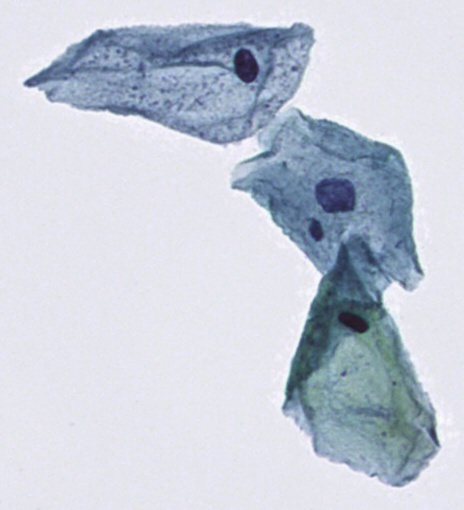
Urine cytology, liquid-based preparation, Papanicolaou stain.
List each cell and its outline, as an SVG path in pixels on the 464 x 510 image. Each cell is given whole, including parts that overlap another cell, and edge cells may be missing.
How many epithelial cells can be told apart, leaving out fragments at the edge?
3 superficial squamous cells.
- d="M314 33L309 26L302 23L290 27L264 29L244 23H185L172 27L136 25L100 29L78 45L66 49L51 66L31 78L26 85L43 91L50 101L72 105L76 109L108 111L115 115H136L217 145H229L256 137L267 130L283 106L292 99L302 83L310 50L314 45Z": superficial squamous cell
- d="M271 118L258 132L261 153L234 167L230 177L231 187L255 198L256 203L269 212L277 226L296 243L316 269L334 283L372 299H378L390 282L399 284L406 291L415 289L424 273L412 237V184L400 152L384 143L370 141L336 122L312 119L294 107H288Z": superficial squamous cell
- d="M359 235L349 239L339 262L322 277L292 361L282 413L294 420L310 436L318 456L352 467L392 487H404L413 482L439 453L436 415L431 399L418 380L411 359L402 345L393 319L378 300V293L390 282L388 273L372 243Z": superficial squamous cell